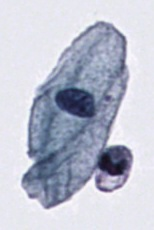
ThinPrep urine specimen, Pap stain; focal planes merged into one sharp picture.
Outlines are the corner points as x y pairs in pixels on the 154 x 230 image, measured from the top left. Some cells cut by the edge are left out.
Superficial squamous cell at [104 21 84 30 63 51 59 63 35 93 27 139 27 151 33 165 24 174 21 184 26 194 46 207 54 207 74 196 95 173 101 149 107 145 113 121 129 82 129 71 125 62 125 35]
Urothelial cell at [125 145 107 146 98 155 93 183 100 191 113 193 128 181 133 167 133 155]
In this view: 1 superficial squamous cell and 1 urothelial cell.